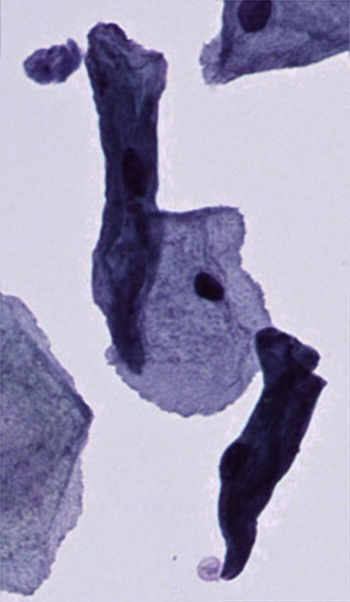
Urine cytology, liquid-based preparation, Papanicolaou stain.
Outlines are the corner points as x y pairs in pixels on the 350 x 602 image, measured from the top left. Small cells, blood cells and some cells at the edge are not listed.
1. Superficial squamous epithelial cell: [96 16 88 22 81 63 88 76 102 131 108 195 89 266 99 311 108 327 111 341 126 361 140 369 148 353 149 357 151 354 150 338 141 325 141 314 148 294 151 270 160 246 165 216 165 201 160 189 156 156 157 107 161 90 173 70 173 58 163 45 140 39 121 21]
2. Superficial squamous epithelial cell: [109 203 103 218 103 242 93 258 92 282 94 300 107 315 113 339 111 359 117 373 141 397 171 413 190 417 213 415 224 410 243 395 258 373 261 362 255 341 260 331 271 325 261 286 241 265 241 248 245 239 243 215 239 209 233 207 159 211 151 199]
3. Superficial squamous epithelial cell: [294 364 283 365 265 376 267 385 247 426 238 440 223 451 219 462 221 492 217 517 227 546 221 568 221 576 226 581 235 579 245 569 255 545 258 519 274 489 291 469 311 425 319 396 327 386 323 378]
In this view: 3 superficial squamous cells.